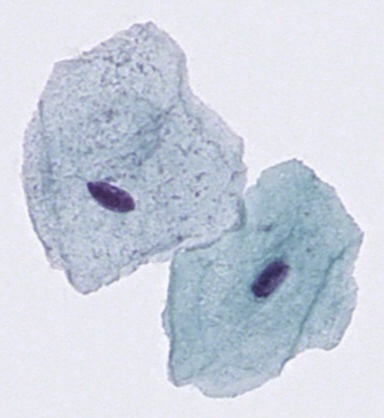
Touching or overlapping cells in a urine cytology slide.
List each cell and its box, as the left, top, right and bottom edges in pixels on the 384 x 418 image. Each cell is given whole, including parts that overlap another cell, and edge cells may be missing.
Superficial squamous cells: left=22, top=23, right=248, bottom=293; left=162, top=159, right=364, bottom=397
2 superficial squamous cells.